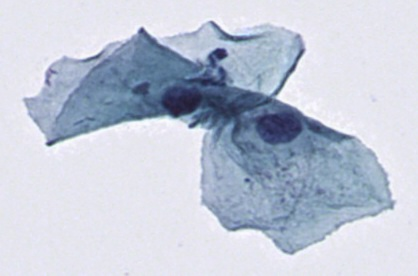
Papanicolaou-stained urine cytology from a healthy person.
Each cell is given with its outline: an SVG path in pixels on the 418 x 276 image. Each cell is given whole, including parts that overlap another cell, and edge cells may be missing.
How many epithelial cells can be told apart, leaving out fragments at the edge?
2 superficial squamous cells.
1. Superficial squamous epithelial cell: d="M305 44L295 33L271 24L257 26L243 36H231L212 20L191 34L175 36L176 43L174 44L171 41L161 44L141 30L125 42L111 43L95 57L57 59L45 73L41 93L28 98L25 106L29 116L46 135L47 142H60L108 126L163 116L181 120L192 128H213L231 120L260 98L281 90L285 80L295 70L305 50Z"
2. Superficial squamous epithelial cell: d="M226 90L223 113L203 137L201 197L203 204L227 230L265 232L281 252L295 254L318 243L348 222L381 214L394 206L386 173L377 156L361 141L308 118L283 101L239 88Z"